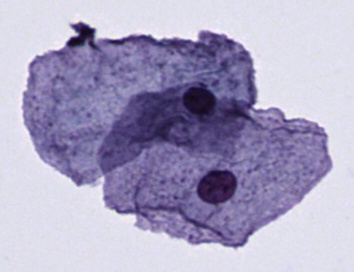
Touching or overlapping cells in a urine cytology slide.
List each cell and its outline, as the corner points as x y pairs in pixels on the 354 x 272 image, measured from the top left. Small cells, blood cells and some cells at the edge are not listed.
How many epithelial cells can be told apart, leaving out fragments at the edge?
Cells identified: 2 superficial squamous cells.
- [253 60 238 42 209 30 198 33 195 40 157 40 145 34 132 34 119 40 75 38 62 49 41 54 29 62 29 79 23 92 24 124 31 134 37 154 48 165 79 186 95 185 105 174 127 164 156 140 167 140 192 154 225 154 230 150 257 103]: superficial squamous epithelial cell
- [135 97 127 104 117 124 105 138 101 148 101 164 105 170 105 206 114 212 133 214 141 230 180 238 191 244 213 242 238 248 253 233 293 208 331 170 333 162 329 157 325 130 310 120 288 120 277 108 251 109 244 104 219 98 199 84]: superficial squamous epithelial cell